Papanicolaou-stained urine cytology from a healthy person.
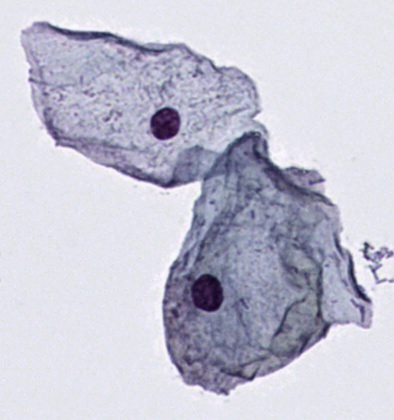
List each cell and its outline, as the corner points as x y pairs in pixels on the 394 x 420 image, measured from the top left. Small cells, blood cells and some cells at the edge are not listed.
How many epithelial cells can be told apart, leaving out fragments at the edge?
In this view: 2 superficial squamous cells.
- [21 34 21 42 29 62 32 102 52 139 65 148 81 152 101 166 119 170 129 178 151 182 162 188 178 188 183 184 202 182 223 173 229 166 231 150 235 144 257 127 255 116 261 112 261 100 255 82 243 70 213 64 209 58 197 54 180 42 138 44 109 32 72 32 48 22 37 22 27 26]: superficial squamous epithelial cell
- [258 122 253 122 247 132 222 153 210 173 201 180 201 192 193 207 193 223 181 246 181 252 171 266 163 297 165 342 173 364 187 384 201 386 220 396 227 396 243 382 271 374 288 365 323 340 335 324 357 324 368 328 373 320 373 303 355 277 350 252 339 243 341 214 338 208 321 190 301 184 290 170 279 170 269 157 267 132]: superficial squamous epithelial cell